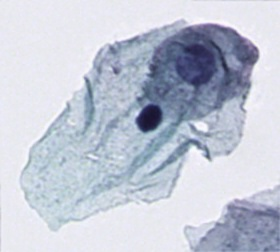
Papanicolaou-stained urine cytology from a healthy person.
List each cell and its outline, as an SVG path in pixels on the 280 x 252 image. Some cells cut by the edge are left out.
1. Superficial squamous epithelial cell: d="M182 22L163 39L152 56L144 91L149 103L154 104L166 118L176 122H202L204 128L202 146L205 152L212 158H221L235 149L240 142L244 127V104L250 92V76L260 57V51L248 38L226 26H192Z"
2. Superficial squamous epithelial cell: d="M250 71L228 66L216 51L193 39L188 32L189 26L184 22L154 28L134 38L102 46L82 88L72 96L60 116L30 150L28 165L20 180L28 204L43 217L48 228L58 230L66 222L88 218L92 214L122 204L156 202L170 196L180 176L184 158L190 149L198 148L208 159L216 160L231 151L241 138L246 120L244 100L250 88Z"
In this view: 2 superficial squamous cells.